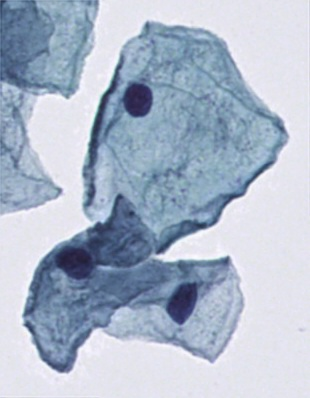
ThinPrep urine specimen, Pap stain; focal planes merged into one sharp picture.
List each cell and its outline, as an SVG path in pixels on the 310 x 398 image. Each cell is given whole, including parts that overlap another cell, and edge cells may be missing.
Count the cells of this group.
In this view: 3 superficial squamous cells.
- d="M206 29L185 25H163L151 21L145 23L140 33L127 41L121 49L112 83L99 102L81 169V207L89 219L97 221L94 226L97 255L104 265L133 267L151 254L163 252L185 235L213 227L226 206L244 194L255 179L275 164L281 149L288 143L289 136L284 123L277 113L266 108L243 80L231 59L227 43Z": superficial squamous cell
- d="M124 199L116 203L107 219L50 250L33 275L23 309V325L29 329L42 360L60 373L73 369L77 352L90 334L97 329L106 328L119 308L146 293L164 275L163 262L152 257L155 253L152 234L143 225L133 206Z": superficial squamous cell
- d="M99 271L85 300V309L93 326L127 341L179 345L207 361H215L225 351L245 306L239 275L233 261L227 257L204 261H164L149 257L130 267H114Z": superficial squamous cell